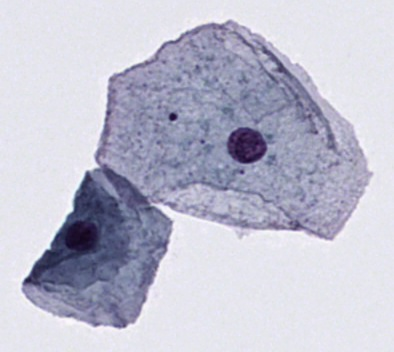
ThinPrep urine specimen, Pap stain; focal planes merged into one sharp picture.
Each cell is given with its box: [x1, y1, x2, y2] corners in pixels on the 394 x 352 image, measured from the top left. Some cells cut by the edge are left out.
Superficial squamous cells: [95, 20, 371, 240]; [23, 168, 173, 328]
Cells identified: 2 superficial squamous cells.